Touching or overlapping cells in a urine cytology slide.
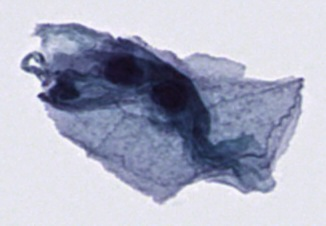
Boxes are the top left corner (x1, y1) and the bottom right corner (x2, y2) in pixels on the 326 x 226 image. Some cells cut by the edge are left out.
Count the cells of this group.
3 superficial squamous cells.
Superficial squamous cell at x1=21, y1=23, x2=179, y2=112
Superficial squamous cell at x1=145, y1=53, x2=305, y2=193
Superficial squamous cell at x1=43, y1=42, x2=213, y2=203